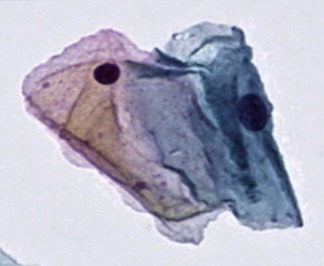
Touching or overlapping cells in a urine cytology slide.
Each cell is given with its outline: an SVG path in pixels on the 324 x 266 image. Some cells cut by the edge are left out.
- d="M32 69L22 83L26 111L55 134L67 162L77 167H90L117 184L128 206L149 212L156 217V227L161 234L169 239L200 245L204 239L206 225L226 210L234 208V191L230 181L232 143L224 116L231 117L236 100L230 80L231 74L248 57L244 35L239 28L207 21L177 34L170 43L171 48L140 51L121 33L113 29H102L82 38Z": superficial squamous epithelial cell
- d="M233 43L216 55L202 76V102L216 127L215 137H205L202 140L208 173L219 197L230 208L232 215L246 228L253 231L298 228L302 225V216L282 153L274 140L272 103L252 63L251 49L243 42Z": superficial squamous epithelial cell
2 superficial squamous cells.